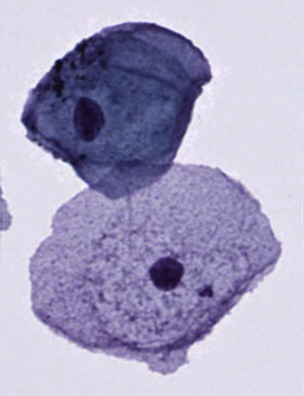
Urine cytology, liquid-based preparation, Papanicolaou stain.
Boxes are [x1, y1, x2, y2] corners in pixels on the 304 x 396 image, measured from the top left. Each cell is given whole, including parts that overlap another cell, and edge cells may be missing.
Superficial squamous cells: [20, 22, 212, 198]; [28, 158, 282, 374]
Cells identified: 2 superficial squamous cells.